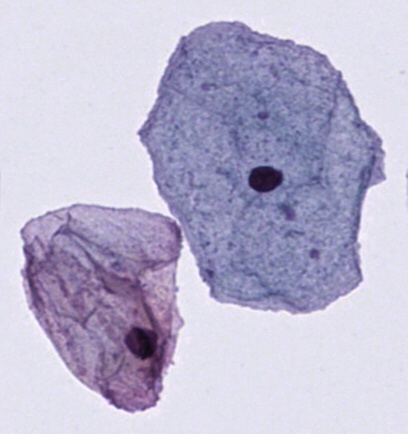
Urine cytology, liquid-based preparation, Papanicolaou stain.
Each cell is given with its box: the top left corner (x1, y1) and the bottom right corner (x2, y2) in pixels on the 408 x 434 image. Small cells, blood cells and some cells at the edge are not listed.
1. Superficial squamous epithelial cell: x1=138, y1=21, x2=384, y2=315
2. Superficial squamous epithelial cell: x1=20, y1=205, x2=184, y2=413
Cells identified: 2 superficial squamous cells.